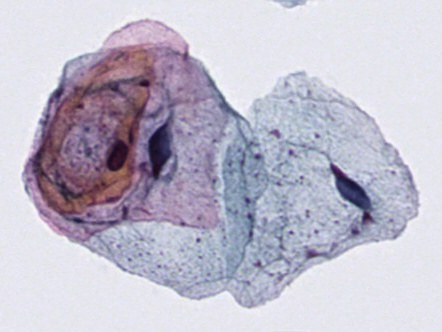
Urine cytology, liquid-based preparation, Papanicolaou stain.
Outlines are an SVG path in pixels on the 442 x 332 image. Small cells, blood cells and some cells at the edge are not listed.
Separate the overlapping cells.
2 superficial squamous cells.
Superficial squamous epithelial cell at d="M133 22L114 31L103 42L101 50L77 56L63 66L61 80L45 104L33 148L23 167V186L44 222L57 234L85 245L101 257L115 262L125 272L163 284L183 297L200 300L216 296L227 288L237 272L249 240L255 200L267 182L262 154L253 140L246 119L228 104L204 65L190 56L183 38L158 21Z"
Superficial squamous epithelial cell at d="M305 72H293L283 76L271 92L249 106L245 133L227 150L223 160L227 287L237 304L244 308H256L279 297L307 269L337 258L353 247L396 239L420 209L419 193L413 174L397 150L384 138L372 117L347 96Z"